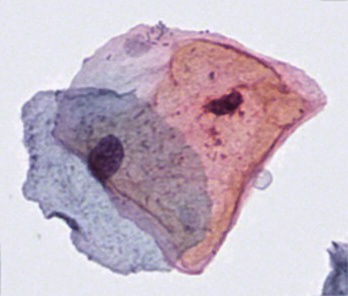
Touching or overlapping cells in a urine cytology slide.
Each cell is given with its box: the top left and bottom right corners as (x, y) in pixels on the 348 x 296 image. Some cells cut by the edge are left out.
Superficial squamous cell at (51, 22), (328, 274)
Superficial squamous cell at (22, 86), (212, 274)
Cells identified: 2 superficial squamous cells.